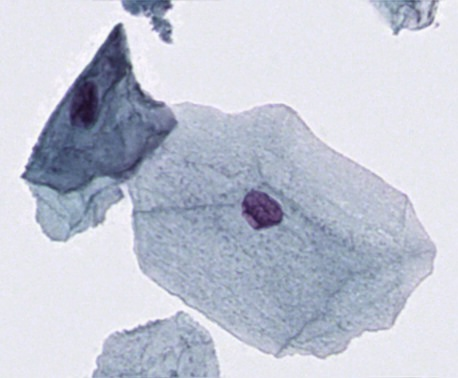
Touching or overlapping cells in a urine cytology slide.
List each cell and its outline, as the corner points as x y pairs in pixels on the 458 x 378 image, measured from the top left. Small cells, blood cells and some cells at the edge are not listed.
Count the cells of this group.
In this view: 2 superficial squamous cells.
Superficial squamous cell at [122 25 116 26 109 33 92 62 75 79 53 111 23 171 23 179 37 203 35 217 46 235 55 241 67 241 69 237 102 222 109 207 123 201 123 185 136 173 140 164 155 153 175 123 169 107 149 97 137 84 131 71 127 34]
Superficial squamous cell at [168 109 166 123 141 146 137 155 137 166 127 180 129 195 133 200 135 253 139 267 145 275 243 343 274 357 309 355 326 359 345 350 351 339 360 333 383 331 395 323 397 315 416 286 433 271 435 259 433 242 421 227 407 197 387 185 375 173 329 149 312 134 303 119 289 106 262 105 241 113 225 113 212 107 179 103]